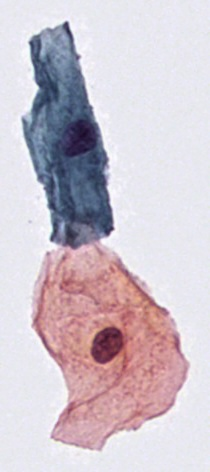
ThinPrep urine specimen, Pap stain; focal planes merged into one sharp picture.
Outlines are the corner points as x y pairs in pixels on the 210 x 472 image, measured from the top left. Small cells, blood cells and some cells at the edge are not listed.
- [61 24 40 31 29 41 33 74 39 88 33 107 23 120 23 133 37 178 47 193 53 218 51 238 63 248 80 250 109 235 113 229 113 210 109 199 109 158 105 152 101 130 87 100 73 32 69 25]: superficial squamous epithelial cell
- [89 240 83 244 51 248 44 256 31 298 31 324 46 352 60 366 69 394 69 402 57 418 51 438 56 442 78 448 101 450 116 433 138 430 147 420 167 414 174 406 177 394 189 376 189 362 181 350 181 338 173 316 158 305 142 279 130 271 118 255 101 243]: superficial squamous epithelial cell
In this view: 2 superficial squamous cells.